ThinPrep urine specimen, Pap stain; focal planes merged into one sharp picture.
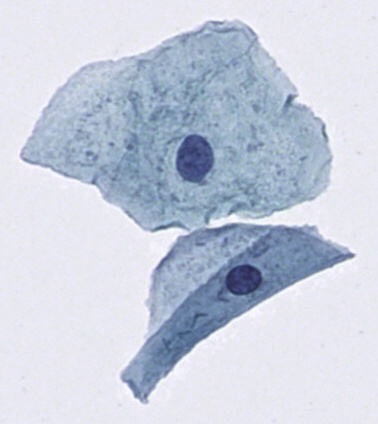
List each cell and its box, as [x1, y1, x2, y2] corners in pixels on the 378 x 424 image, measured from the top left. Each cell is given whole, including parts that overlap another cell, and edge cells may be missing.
Superficial squamous cell at [21, 20, 333, 232]
Superficial squamous cell at [121, 222, 353, 402]
Cells identified: 2 superficial squamous cells.